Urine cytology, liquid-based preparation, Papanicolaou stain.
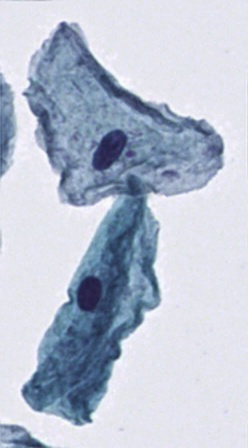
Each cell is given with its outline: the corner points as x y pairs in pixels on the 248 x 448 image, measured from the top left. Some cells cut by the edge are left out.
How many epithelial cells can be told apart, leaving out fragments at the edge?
2 superficial squamous cells.
1. Superficial squamous cell: [56 26 30 60 30 83 26 88 26 100 38 121 34 138 60 176 58 196 64 204 90 206 109 196 173 196 197 190 215 177 224 164 224 141 206 120 178 115 160 102 140 100 122 88 116 78 101 67 90 53 86 38 78 25 62 22]
2. Superficial squamous cell: [133 173 126 175 120 196 98 227 69 285 69 301 61 305 41 340 37 369 21 390 31 411 53 416 78 429 88 427 91 417 105 399 113 369 121 358 121 343 139 332 144 319 161 307 160 287 155 275 161 227 146 204 146 182]